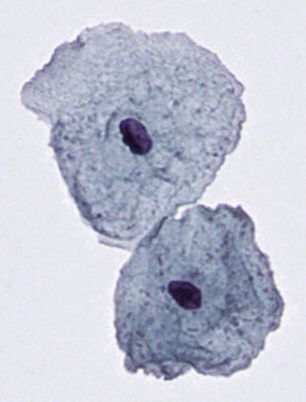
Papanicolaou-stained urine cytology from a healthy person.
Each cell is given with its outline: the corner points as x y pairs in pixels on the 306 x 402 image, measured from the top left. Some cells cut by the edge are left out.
- [105 23 89 27 73 41 61 44 49 63 24 84 21 100 27 109 51 124 49 143 57 159 57 166 86 224 101 242 108 246 135 249 170 220 179 207 193 205 201 199 225 157 238 145 247 113 241 101 242 82 215 54 183 33 145 33 134 31 124 23]: superficial squamous cell
- [239 206 193 205 181 217 161 221 135 248 119 274 113 299 115 338 125 353 125 369 129 373 143 371 159 379 177 379 189 371 213 377 230 377 250 367 263 351 268 335 281 324 285 301 275 283 269 257 255 242 255 225]: superficial squamous cell
2 superficial squamous cells.